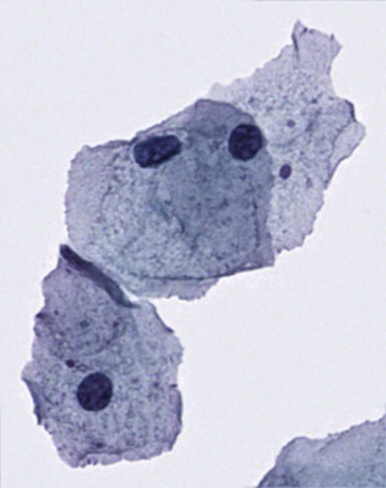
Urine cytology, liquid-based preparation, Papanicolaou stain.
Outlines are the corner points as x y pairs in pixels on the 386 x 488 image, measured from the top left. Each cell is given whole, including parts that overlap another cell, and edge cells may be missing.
- [295 15 290 20 285 40 256 70 238 81 211 83 206 86 164 143 146 181 147 202 154 215 178 235 199 259 229 274 243 275 260 271 281 261 299 243 309 243 317 207 331 184 334 172 364 143 368 135 365 122 353 111 349 101 333 89 328 80 340 49 337 40 322 29 307 27]: superficial squamous cell
- [249 111 230 102 203 98 192 103 183 112 137 132 131 140 113 140 80 149 71 162 65 192 65 223 69 244 76 255 94 267 102 277 131 296 147 299 175 296 185 300 197 300 206 295 223 276 273 265 277 248 268 225 273 192 273 162 263 130]: superficial squamous cell
- [65 245 61 248 59 266 43 280 45 304 33 325 33 359 21 370 21 377 33 396 35 418 52 437 62 460 73 467 113 464 123 460 138 462 154 458 173 448 183 424 183 396 177 380 179 365 183 360 181 342 151 302 131 301 113 278]: superficial squamous cell
3 superficial squamous cells.